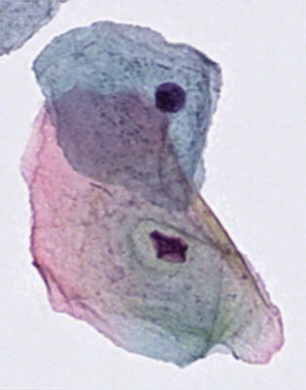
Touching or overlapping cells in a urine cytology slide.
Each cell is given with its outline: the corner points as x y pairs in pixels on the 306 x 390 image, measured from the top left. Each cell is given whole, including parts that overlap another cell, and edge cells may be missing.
- [54 38 33 63 33 72 47 99 45 109 57 127 59 145 72 166 96 183 131 189 151 203 166 209 183 209 197 197 197 192 207 177 203 151 223 85 221 67 196 48 185 43 166 41 157 31 138 25 99 21]: superficial squamous cell
- [49 97 37 115 19 169 29 191 29 253 32 263 45 281 52 308 59 313 88 322 101 335 125 351 165 360 180 367 187 367 211 353 227 353 249 365 269 363 285 341 283 316 247 257 238 250 207 201 198 194 195 179 182 165 175 149 165 113 145 93 131 87 75 85]: superficial squamous cell
In this view: 2 superficial squamous cells.